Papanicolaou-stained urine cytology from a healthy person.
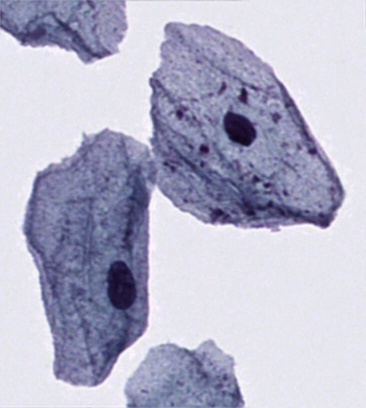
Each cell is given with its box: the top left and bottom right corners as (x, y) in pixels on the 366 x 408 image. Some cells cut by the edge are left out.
Superficial squamous epithelial cell at (151, 22), (345, 230)
Superficial squamous epithelial cell at (23, 130), (159, 386)
Cells identified: 2 superficial squamous cells.